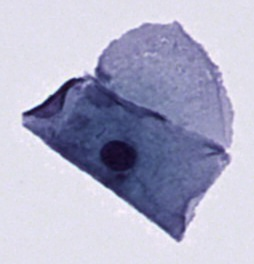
ThinPrep urine specimen, Pap stain; focal planes merged into one sharp picture.
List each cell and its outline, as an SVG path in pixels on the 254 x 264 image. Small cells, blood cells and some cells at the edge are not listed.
Superficial squamous epithelial cell at d="M105 48L95 69V97L107 130L113 138L157 154H206L223 150L229 145L233 136V109L225 92L220 70L204 48L185 32L179 22L145 24L132 29Z"
Superficial squamous epithelial cell at d="M24 113L21 117L24 127L135 206L141 214L176 240H183L201 199L231 162L228 151L213 140L173 125L151 109L125 100L88 76L71 78L45 102Z"
In this view: 2 superficial squamous cells.